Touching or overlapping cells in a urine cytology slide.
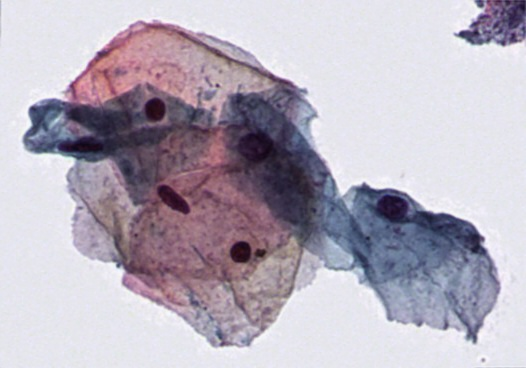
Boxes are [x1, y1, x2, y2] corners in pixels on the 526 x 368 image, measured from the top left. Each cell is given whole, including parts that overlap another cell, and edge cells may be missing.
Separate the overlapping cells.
In this view: 6 superficial squamous cells.
Superficial squamous cells: [64, 22, 302, 204]; [23, 86, 217, 202]; [220, 79, 372, 273]; [67, 123, 314, 281]; [124, 152, 329, 349]; [326, 182, 501, 342]